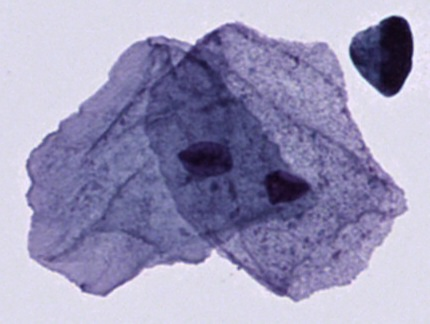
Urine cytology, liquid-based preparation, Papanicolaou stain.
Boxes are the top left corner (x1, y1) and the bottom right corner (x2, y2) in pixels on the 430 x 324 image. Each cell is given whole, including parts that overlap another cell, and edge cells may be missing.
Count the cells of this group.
In this view: 3 superficial squamous cells.
1. Superficial squamous epithelial cell: x1=349, y1=16, x2=413, y2=96
2. Superficial squamous epithelial cell: x1=145, y1=22, x2=407, y2=302
3. Superficial squamous epithelial cell: x1=25, y1=36, x2=319, y2=296